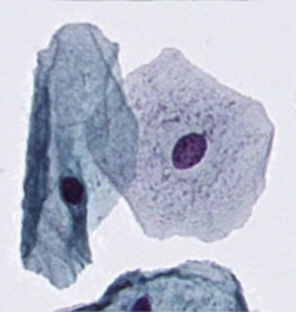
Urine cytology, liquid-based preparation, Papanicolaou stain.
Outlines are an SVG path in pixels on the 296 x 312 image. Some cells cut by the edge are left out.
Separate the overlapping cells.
In this view: 2 superficial squamous cells.
- d="M86 22L66 24L55 31L49 45L39 52L34 71V93L30 107L26 175L22 195L20 256L26 269L46 277L56 288L72 286L83 268L90 264L88 235L106 220L136 174L138 125L126 103L120 84V50L118 44L103 35L98 27Z": superficial squamous epithelial cell
- d="M167 48L148 65L140 66L129 73L118 88L101 99L88 124V146L103 174L130 204L147 236L158 240L170 236H190L204 242H217L246 222L252 206L265 187L274 127L260 102L232 91L188 62L179 50Z": superficial squamous epithelial cell